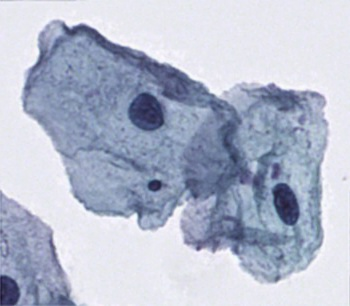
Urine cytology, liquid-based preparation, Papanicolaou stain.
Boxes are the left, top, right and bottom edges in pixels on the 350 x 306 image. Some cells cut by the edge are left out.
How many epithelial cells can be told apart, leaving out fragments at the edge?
In this view: 2 superficial squamous cells.
- left=21, top=25, right=249, bottom=231: superficial squamous epithelial cell
- left=181, top=83, right=329, bottom=285: superficial squamous epithelial cell